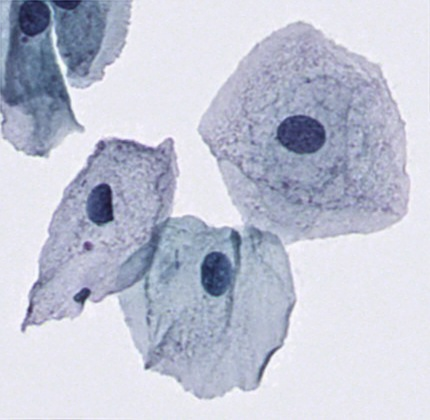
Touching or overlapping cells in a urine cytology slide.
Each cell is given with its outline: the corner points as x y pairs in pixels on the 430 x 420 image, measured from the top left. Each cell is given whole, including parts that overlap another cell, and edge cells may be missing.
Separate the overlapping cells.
4 superficial squamous cells.
Superficial squamous epithelial cell at [25 0 7 5 3 9 1 134 5 141 25 154 43 158 66 135 78 130 79 124 73 116 67 86 59 70 51 37 51 6 41 0]
Superficial squamous epithelial cell at [283 27 257 44 243 58 231 78 216 94 199 120 197 128 200 137 217 158 225 186 245 226 262 230 275 236 280 242 290 244 298 240 330 238 344 234 371 234 394 225 403 218 409 208 411 184 405 171 405 128 385 84 381 68 331 42 307 22 295 22]
Superficial squamous epithelial cell at [173 138 167 138 157 146 122 138 103 138 95 144 86 164 63 192 63 198 49 224 49 235 39 258 39 276 29 294 24 327 32 328 48 320 77 318 85 301 98 302 111 293 129 288 148 272 155 260 159 244 159 227 169 218 173 208 179 178]
Superficial squamous epithelial cell at [167 217 157 224 144 245 129 256 117 277 118 301 131 336 143 354 145 368 150 372 175 378 187 391 204 400 217 398 232 388 249 392 261 384 265 367 283 346 289 330 289 316 297 301 291 265 283 243 272 233 257 228 240 230 231 226 209 226 192 214]